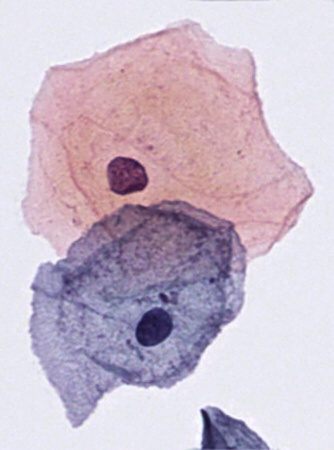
Touching or overlapping cells in a urine cytology slide.
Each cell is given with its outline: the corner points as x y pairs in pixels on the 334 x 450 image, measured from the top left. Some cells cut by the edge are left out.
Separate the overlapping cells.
In this view: 2 superficial squamous cells.
1. Superficial squamous cell: [195 21 177 21 163 31 127 41 83 61 54 66 45 73 40 91 31 105 31 152 27 166 27 189 21 205 25 223 33 233 50 243 62 263 83 284 93 300 103 307 125 299 156 301 170 291 243 267 249 259 265 255 296 224 313 193 307 173 278 146 267 129 257 89 257 67 251 53 247 49 222 47]
2. Superficial squamous cell: [226 221 183 201 166 201 149 207 129 205 97 223 78 240 66 258 57 263 45 263 38 269 31 285 31 348 48 381 59 394 72 426 81 427 101 398 119 385 167 389 190 376 219 331 238 316 245 302 245 268 249 259 235 229]